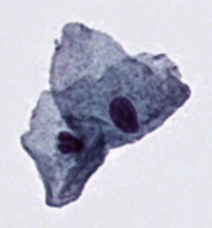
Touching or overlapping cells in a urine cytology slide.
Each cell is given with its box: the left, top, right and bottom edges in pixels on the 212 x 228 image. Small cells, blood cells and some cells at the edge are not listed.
Superficial squamous epithelial cell at left=50, top=22, right=190, bottom=148
Superficial squamous epithelial cell at left=20, top=78, right=118, bottom=208
In this view: 2 superficial squamous cells.